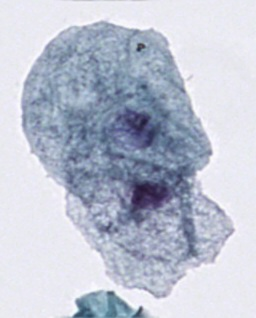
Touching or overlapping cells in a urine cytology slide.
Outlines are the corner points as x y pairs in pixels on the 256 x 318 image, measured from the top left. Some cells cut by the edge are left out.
1. Superficial squamous epithelial cell: [55 36 26 79 22 93 22 126 30 148 44 169 57 182 78 196 88 199 119 183 133 186 147 195 158 195 170 191 182 179 188 179 209 162 212 155 210 141 192 109 170 45 164 36 152 29 126 29 106 21 83 27 70 27]
2. Superficial squamous epithelial cell: [102 139 94 150 84 156 69 178 67 215 87 242 104 257 108 276 116 285 126 289 142 289 156 298 164 299 190 269 207 265 218 257 220 249 234 233 233 221 203 193 193 171 170 165 150 151 133 150 112 139]
2 superficial squamous cells.